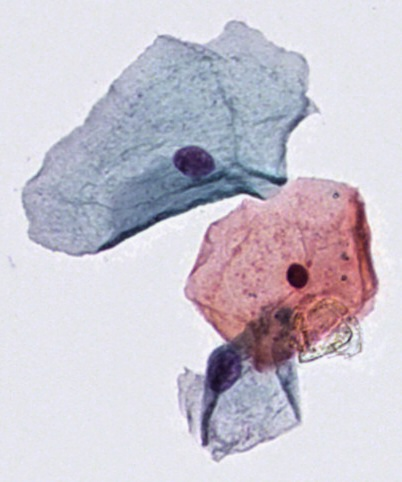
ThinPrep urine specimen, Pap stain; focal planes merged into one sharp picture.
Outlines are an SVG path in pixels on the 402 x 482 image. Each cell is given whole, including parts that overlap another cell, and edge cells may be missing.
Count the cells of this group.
In this view: 3 superficial squamous cells.
1. Superficial squamous cell: d="M308 63L299 54L275 46L265 35L243 21L227 24L221 35L207 45L180 41L170 35L159 36L113 81L105 95L92 107L84 123L47 151L38 174L23 187L21 201L29 221V239L52 251L68 255H91L111 248L167 217L185 213L193 207L233 197H247L257 201L270 200L289 180V135L306 116L317 109L307 95Z"
2. Superficial squamous cell: d="M351 185L328 179L299 177L269 193L246 196L233 211L207 228L193 268L185 280L183 293L225 341H231L247 353L268 347L277 361H285L294 355L306 360L325 355L323 346L328 341L358 331L359 323L375 309L379 277L371 257V229L365 212V201L359 191Z"
3. Superficial squamous cell: d="M288 307H277L257 317L237 337L225 345H219L209 355L205 376L199 379L198 384L193 382L192 377L195 374L185 372L182 375V412L210 457L217 461L231 453H240L274 439L302 423L301 393L295 367L297 337L293 330V316Z"